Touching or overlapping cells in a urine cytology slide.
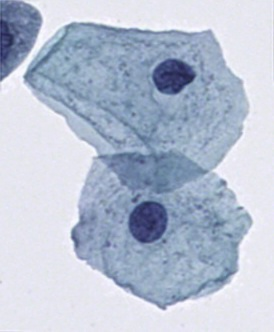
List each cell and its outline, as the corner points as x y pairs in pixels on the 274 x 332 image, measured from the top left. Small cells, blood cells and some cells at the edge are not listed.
1. Superficial squamous epithelial cell: [25 72 25 84 43 104 62 115 74 133 98 149 113 172 125 184 172 190 207 170 213 170 227 150 240 139 243 120 249 112 243 82 227 68 215 34 207 30 150 32 139 28 112 28 91 22 74 22 54 33]
2. Superficial squamous epithelial cell: [99 156 92 164 79 196 79 222 71 232 75 255 79 260 109 276 115 284 133 296 139 296 161 308 169 308 181 300 205 298 219 292 233 279 239 268 239 246 253 220 246 209 238 204 233 190 221 177 177 152 120 152]
Cells identified: 2 superficial squamous cells.